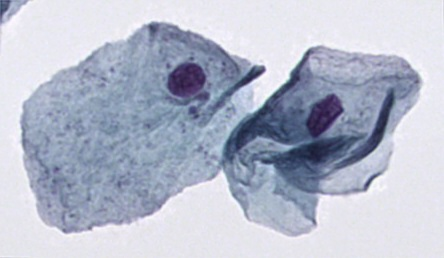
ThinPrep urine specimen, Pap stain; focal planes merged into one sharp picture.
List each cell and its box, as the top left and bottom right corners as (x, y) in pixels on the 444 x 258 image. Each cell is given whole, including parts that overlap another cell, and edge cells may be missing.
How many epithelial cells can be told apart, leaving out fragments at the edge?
Cells identified: 2 superficial squamous cells.
Superficial squamous cells: (20, 23), (264, 233); (222, 45), (422, 235)